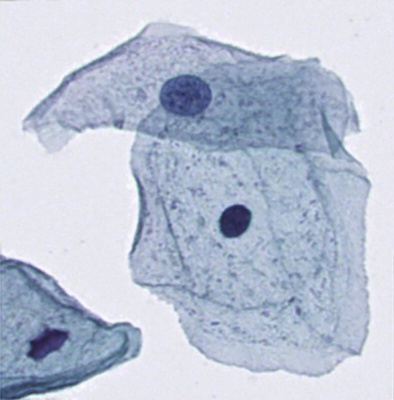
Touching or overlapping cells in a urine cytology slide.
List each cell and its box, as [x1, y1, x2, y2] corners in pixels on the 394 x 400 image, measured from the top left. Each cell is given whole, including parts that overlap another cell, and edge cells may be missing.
Superficial squamous cells: [23, 22, 359, 152]; [128, 55, 369, 378]; [1, 257, 143, 399]
In this view: 3 superficial squamous cells.